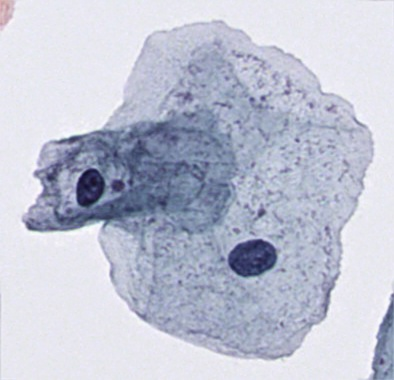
Touching or overlapping cells in a urine cytology slide.
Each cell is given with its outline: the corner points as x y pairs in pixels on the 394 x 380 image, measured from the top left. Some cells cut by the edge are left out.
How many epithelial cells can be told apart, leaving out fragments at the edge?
Cells identified: 2 superficial squamous cells.
- [153 32 146 40 127 80 123 103 105 128 114 140 117 153 130 177 129 186 110 204 99 231 99 245 111 267 111 282 118 295 141 320 171 336 233 358 280 360 294 353 307 332 322 321 329 310 332 290 341 271 341 229 356 211 363 188 363 176 373 158 373 137 368 128 357 120 350 103 335 94 324 92 316 75 303 62 279 47 257 46 240 30 230 28 222 22 199 22 173 30]: superficial squamous cell
- [239 156 230 137 209 116 153 122 124 134 106 128 52 140 40 150 35 178 41 186 41 192 25 213 23 224 34 232 63 232 106 220 123 220 161 210 175 215 189 230 203 229 219 222 235 198 235 176 239 167]: superficial squamous cell